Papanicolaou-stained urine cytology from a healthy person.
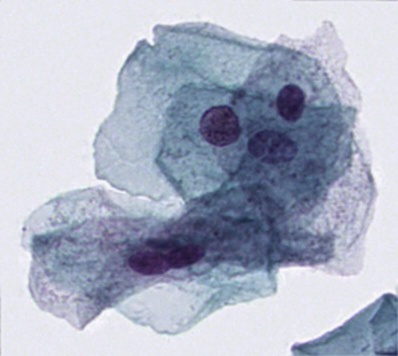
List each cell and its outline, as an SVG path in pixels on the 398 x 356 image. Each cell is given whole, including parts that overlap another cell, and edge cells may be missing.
Superficial squamous cell at d="M331 18L321 21L309 39L280 34L270 42L234 96L215 147L219 158L243 182L265 216L272 266L278 269L312 268L337 275L359 274L364 268L369 227L379 195L369 137L362 119V92L347 72V48L338 34L336 20Z"
Superficial squamous cell at d="M157 25L153 28V43H138L119 70L113 111L98 130L93 144L95 174L116 189L158 202L178 198L183 202L187 215L202 222L233 220L247 212H253L260 217L265 226L271 259L286 225L292 220L302 225L311 224L323 209L331 188L351 168L355 153L357 113L328 99L326 84L314 58L287 41L279 40L265 44L206 22Z"
Superficial squamous cell at d="M180 88L165 124L157 165L174 182L185 200L224 229L241 232L256 228L280 236L301 229L325 206L330 187L353 161V134L359 113L357 106H303L287 99L254 92L243 86L210 89L185 85Z"
Superficial squamous cell at d="M281 208L274 197L264 189L236 184L171 204L127 196L103 186L63 192L35 210L23 226L21 241L33 258L29 273V290L38 307L57 315L78 330L86 328L103 310L118 308L138 325L161 334H183L215 310L232 304L253 302L277 292V244Z"
Cells identified: 4 superficial squamous cells.